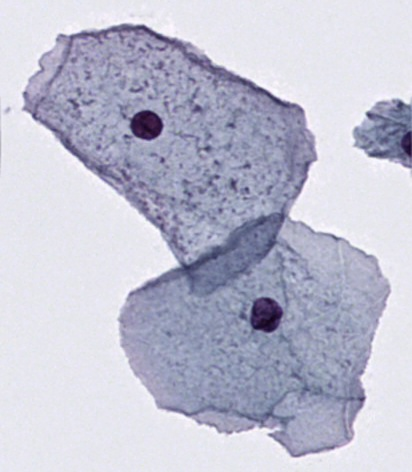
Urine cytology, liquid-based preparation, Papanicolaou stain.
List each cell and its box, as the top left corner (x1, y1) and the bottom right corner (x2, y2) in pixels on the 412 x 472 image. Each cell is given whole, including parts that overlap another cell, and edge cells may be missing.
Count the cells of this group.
Cells identified: 2 superficial squamous cells.
Superficial squamous cells: x1=24, y1=24, x2=316, y2=294; x1=118, y1=214, x2=390, y2=456